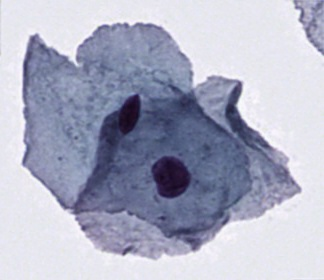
Touching or overlapping cells in a urine cytology slide.
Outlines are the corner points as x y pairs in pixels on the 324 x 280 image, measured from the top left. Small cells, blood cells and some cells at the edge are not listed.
- [32 35 28 41 28 52 22 69 22 102 26 119 26 150 22 159 24 168 56 196 63 208 72 213 105 210 148 214 159 207 164 201 167 180 182 175 186 169 186 152 192 144 187 130 198 116 198 108 192 99 194 76 190 60 182 54 170 34 156 24 105 24 78 46 76 63 47 46 38 35]: superficial squamous cell
- [299 185 288 172 285 156 270 146 280 159 266 164 261 173 256 174 251 167 247 149 242 141 222 120 204 109 192 94 175 98 150 98 140 101 128 116 119 118 108 127 96 169 84 188 76 209 76 220 92 244 106 254 141 256 158 260 164 256 183 256 197 252 230 221 247 220 264 214 268 208 298 194]: superficial squamous cell
In this view: 2 superficial squamous cells.